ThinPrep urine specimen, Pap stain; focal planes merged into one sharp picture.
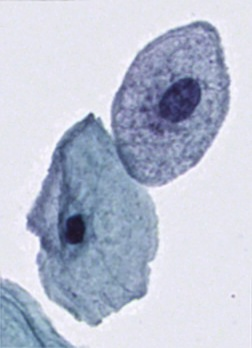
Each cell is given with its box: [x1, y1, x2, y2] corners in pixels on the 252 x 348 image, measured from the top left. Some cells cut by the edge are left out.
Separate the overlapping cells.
In this view: 2 superficial squamous cells.
Superficial squamous cells: [110, 20, 230, 188]; [26, 114, 160, 328]